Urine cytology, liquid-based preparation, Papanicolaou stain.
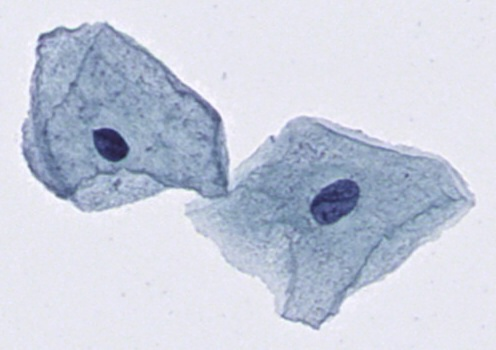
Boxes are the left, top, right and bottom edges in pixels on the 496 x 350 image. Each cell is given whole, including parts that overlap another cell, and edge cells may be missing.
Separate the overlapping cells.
2 superficial squamous cells.
Superficial squamous cell at left=22, top=23, right=228, bottom=211
Superficial squamous cell at left=186, top=117, right=476, bottom=329